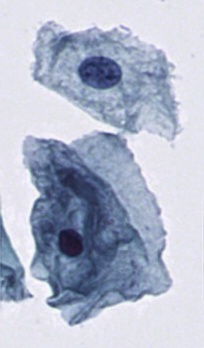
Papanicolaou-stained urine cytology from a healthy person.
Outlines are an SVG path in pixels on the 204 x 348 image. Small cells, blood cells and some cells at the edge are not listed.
- d="M40 28L34 42L35 58L32 64V76L38 83L62 94L94 119L126 134L151 132L170 142L180 134L178 106L170 84L172 65L160 48L142 41L124 26L112 30L88 28L75 33L66 31L55 22H48Z": superficial squamous cell
- d="M105 130H94L70 144L36 136H27L22 142L24 162L32 184L40 194L30 214V227L34 236V255L30 273L34 278L48 284L49 306L60 310L65 320L73 326L94 318L104 308L122 302H134L142 296H158L168 292L172 286L162 260L166 232L158 201L145 183L125 140Z": superficial squamous cell
In this view: 2 superficial squamous cells.